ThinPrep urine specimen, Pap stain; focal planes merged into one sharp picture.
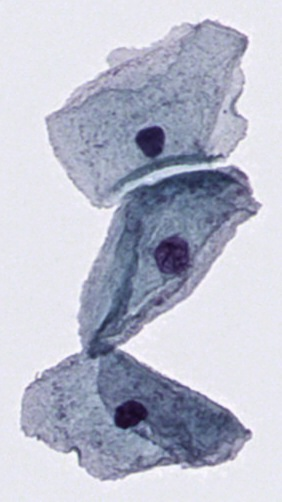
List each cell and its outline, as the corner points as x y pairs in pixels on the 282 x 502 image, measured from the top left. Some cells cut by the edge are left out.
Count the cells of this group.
3 superficial squamous cells.
1. Superficial squamous cell: [244 34 210 19 197 25 183 23 174 27 165 39 145 49 111 51 107 56 108 69 71 93 65 107 49 115 47 135 52 151 71 181 86 194 88 200 102 208 111 207 128 189 138 189 139 183 160 169 193 169 226 162 247 135 249 127 246 118 237 109 238 97 245 86 241 59 248 40]
2. Superficial squamous cell: [237 167 197 169 165 177 157 183 137 186 127 193 112 217 107 239 97 259 93 261 79 296 77 321 81 343 87 355 97 359 109 357 144 325 187 299 196 289 238 226 261 208 253 197 249 179]
3. Superficial squamous cell: [23 396 23 432 59 453 73 454 84 470 105 481 122 479 154 467 179 465 187 469 200 469 231 461 251 437 251 431 221 404 183 383 161 375 129 353 115 347 100 346 68 356 38 376 25 389]